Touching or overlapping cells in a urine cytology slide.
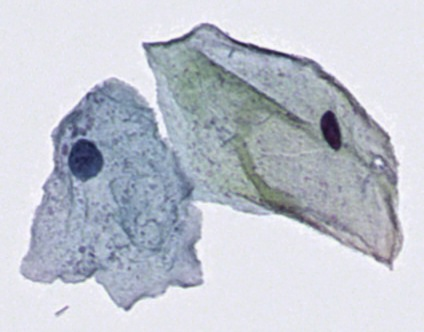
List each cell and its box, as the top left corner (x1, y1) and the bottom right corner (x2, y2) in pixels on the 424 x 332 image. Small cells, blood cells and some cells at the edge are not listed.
- x1=144, y1=22, x2=404, y2=266: superficial squamous epithelial cell
- x1=20, y1=78, x2=204, y2=310: superficial squamous epithelial cell
Cells identified: 2 superficial squamous cells.